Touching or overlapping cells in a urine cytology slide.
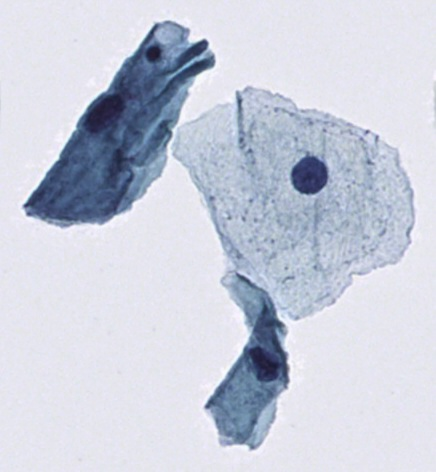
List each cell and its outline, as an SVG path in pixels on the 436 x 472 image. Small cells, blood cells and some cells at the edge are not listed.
- d="M208 44L202 40H192L189 30L176 22L156 24L140 48L122 64L111 87L100 94L82 114L58 162L50 168L25 204V212L48 224L67 228L76 224H104L117 214L128 211L165 168L166 146L180 120L190 85L197 75L214 64Z": superficial squamous cell
- d="M243 88L234 101L210 109L190 122H184L173 138L170 153L186 166L191 180L201 193L216 226L231 272L246 278L267 297L270 308L283 318L301 320L335 303L352 282V276L396 264L412 239L416 220L414 193L410 180L402 169L398 152L382 142L374 132L320 110H300L286 97L262 88Z": superficial squamous cell
- d="M228 272L222 278L224 288L243 310L252 332L239 359L209 398L206 411L216 424L218 439L222 445L258 448L272 426L279 396L290 384V363L284 346L288 328L278 319L275 304L268 293L242 274Z": superficial squamous cell
In this view: 3 superficial squamous cells.